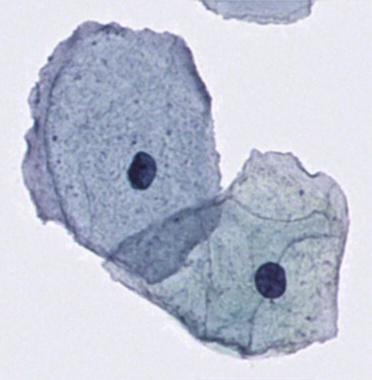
ThinPrep urine specimen, Pap stain; focal planes merged into one sharp picture.
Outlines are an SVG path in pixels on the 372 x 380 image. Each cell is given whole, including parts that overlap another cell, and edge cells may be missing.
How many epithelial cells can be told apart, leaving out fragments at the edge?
In this view: 2 superficial squamous cells.
Superficial squamous epithelial cell at d="M89 20L54 49L38 74V84L29 93L28 104L34 124L26 134L28 150L22 162V178L40 220L61 223L80 246L106 260H112L128 271L159 280L176 272L188 254L212 234L219 222L224 194L220 179V158L214 140L212 100L199 76L188 44L171 32H158L150 28L130 30L115 22L100 24Z"
Superficial squamous epithelial cell at d="M284 152H252L240 174L226 190L164 217L118 244L104 262L106 272L116 282L128 286L176 318L193 337L219 354L243 360L261 356H287L313 344L334 339L338 334L340 264L344 258L348 234V202L330 176L324 172H307L299 159Z"